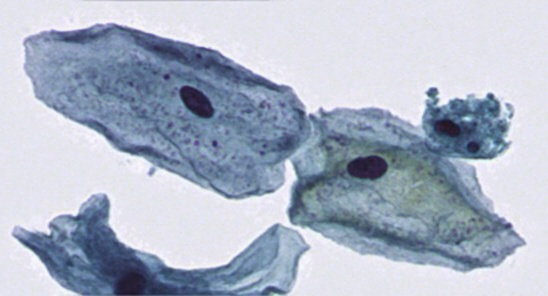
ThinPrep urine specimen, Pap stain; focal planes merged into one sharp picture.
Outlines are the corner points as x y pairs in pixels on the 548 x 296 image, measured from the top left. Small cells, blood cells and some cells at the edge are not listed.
- [25 40 24 70 31 78 38 98 45 105 66 118 92 128 116 149 145 158 164 170 170 170 230 200 243 200 279 188 286 178 284 161 297 153 310 134 310 117 295 91 284 84 272 83 246 70 215 50 166 40 115 24 100 24 66 32 46 30]: superficial squamous epithelial cell
- [429 89 422 115 422 129 444 154 468 160 491 160 507 150 510 145 510 113 495 97 462 98 439 104 437 92]: superficial squamous epithelial cell
- [308 118 299 144 292 154 292 166 298 179 290 194 290 223 314 230 342 246 348 246 358 254 383 256 396 262 443 266 461 272 496 267 523 246 523 238 494 212 490 200 482 194 473 168 464 162 450 160 412 124 382 108 335 108 318 112]: superficial squamous epithelial cell
In this view: 3 superficial squamous cells.